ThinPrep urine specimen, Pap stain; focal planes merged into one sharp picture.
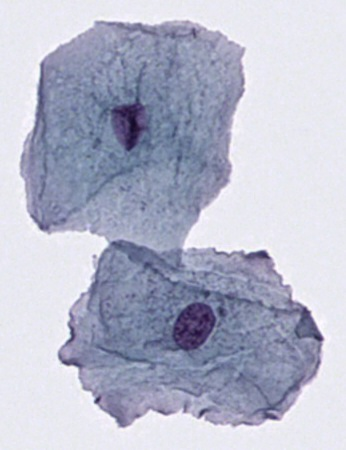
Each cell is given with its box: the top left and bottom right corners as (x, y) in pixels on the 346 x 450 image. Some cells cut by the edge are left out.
Superficial squamous cells: (21, 20), (246, 276); (57, 241), (325, 427)
2 superficial squamous cells.